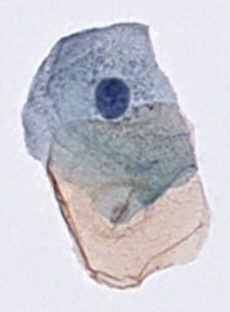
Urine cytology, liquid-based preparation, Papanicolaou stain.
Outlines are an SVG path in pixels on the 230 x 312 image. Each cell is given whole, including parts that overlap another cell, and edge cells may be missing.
- d="M141 22H123L103 28H91L61 38L39 66L21 113L25 142L30 154L41 160L57 178L87 190L109 212H121L131 206L152 204L172 188L186 183L197 172L193 130L177 106L175 92L167 77L156 64L146 25Z": superficial squamous epithelial cell
- d="M177 110H130L111 118L74 122L63 127L53 138L45 158V170L51 190L67 224L73 254L89 278L99 285L116 290H134L155 272L189 264L198 257L205 246L211 227V211L205 198L203 183L197 175L193 129L185 116Z": superficial squamous epithelial cell
In this view: 2 superficial squamous cells.